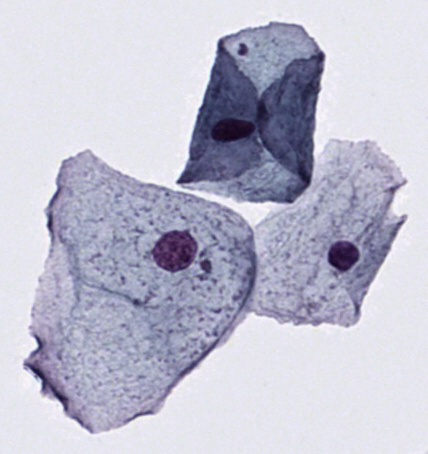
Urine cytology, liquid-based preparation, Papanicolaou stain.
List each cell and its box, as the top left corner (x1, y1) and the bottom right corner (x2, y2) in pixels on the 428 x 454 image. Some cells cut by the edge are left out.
1. Superficial squamous cell: x1=178, y1=23, x2=324, y2=204
2. Superficial squamous cell: x1=246, y1=139, x2=406, y2=327
3. Superficial squamous cell: x1=24, y1=151, x2=258, y2=433
Cells identified: 3 superficial squamous cells.